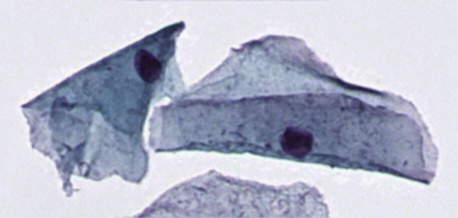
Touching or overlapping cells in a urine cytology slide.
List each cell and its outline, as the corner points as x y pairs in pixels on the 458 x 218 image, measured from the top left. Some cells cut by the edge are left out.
1. Superficial squamous cell: [147 131 150 147 165 153 253 153 337 169 379 171 419 183 432 182 439 161 437 146 418 111 410 102 391 93 341 81 333 69 304 42 296 37 267 35 233 50 212 74 201 79 173 102 157 107 150 117]
2. Superficial squamous cell: [185 24 178 21 165 26 155 34 81 69 23 105 21 110 31 128 31 145 52 160 66 192 69 193 69 179 75 175 94 181 109 175 119 175 131 183 145 178 149 168 149 155 143 139 145 119 153 103 162 97 175 97 182 91 183 81 175 60 175 45]
2 superficial squamous cells.